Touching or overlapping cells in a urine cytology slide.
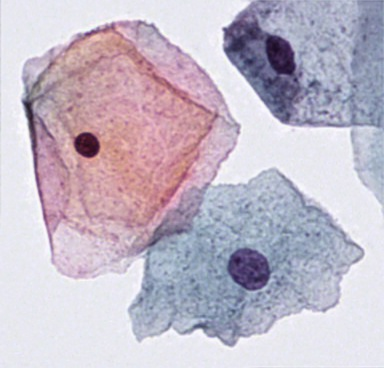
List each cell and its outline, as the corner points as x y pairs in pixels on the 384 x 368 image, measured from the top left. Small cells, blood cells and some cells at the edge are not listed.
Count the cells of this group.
In this view: 2 superficial squamous cells.
- [148 22 111 22 88 32 80 32 68 44 54 46 41 56 31 58 22 68 22 103 28 118 34 152 36 188 42 204 44 224 50 236 50 258 54 268 69 278 97 278 102 274 126 272 133 261 150 246 187 229 201 210 204 194 217 176 219 166 231 155 240 136 240 125 232 118 212 78]: superficial squamous cell
- [364 250 346 234 325 207 299 191 276 168 256 174 246 184 216 184 208 188 191 188 180 196 167 214 144 256 144 276 140 292 128 310 132 332 138 340 145 340 168 330 175 330 180 334 190 334 198 330 232 346 240 338 258 336 269 331 278 319 302 310 326 312 340 302 340 282 352 264 363 258]: superficial squamous cell